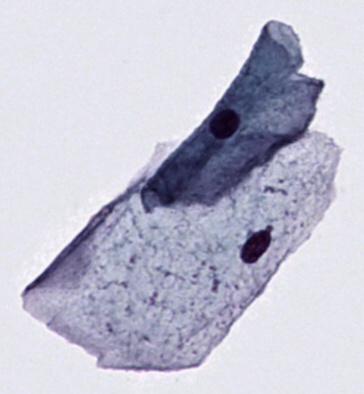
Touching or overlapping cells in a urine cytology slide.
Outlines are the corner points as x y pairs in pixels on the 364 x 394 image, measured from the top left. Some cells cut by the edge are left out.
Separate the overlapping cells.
In this view: 2 superficial squamous cells.
- [290 26 281 21 269 21 264 25 250 57 214 111 179 148 167 156 162 165 157 167 154 177 146 183 144 199 147 205 171 209 190 205 213 205 228 195 251 172 271 160 284 146 307 132 316 113 316 101 324 84 321 79 298 72 302 66 302 49]: superficial squamous epithelial cell
- [342 152 327 134 308 127 299 129 268 121 263 117 250 120 234 135 224 139 196 138 175 150 154 175 140 176 130 183 122 195 100 209 58 257 28 285 22 294 22 306 49 330 89 352 103 369 179 371 202 365 237 318 266 289 282 263 312 235 336 198 334 179]: superficial squamous epithelial cell